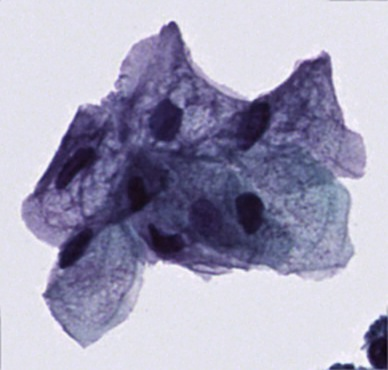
Touching or overlapping cells in a urine cytology slide.
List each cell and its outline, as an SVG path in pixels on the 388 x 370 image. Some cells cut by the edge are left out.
- d="M176 23H169L159 34L139 41L130 49L122 61L114 93L104 101L112 115L114 129L128 149L127 172L142 177L148 185L149 196L152 197L175 173L203 156L214 144L222 142L232 150L246 147L260 137L264 127L252 103L234 90L212 82L204 75L189 53Z": superficial squamous cell
- d="M366 170L364 141L358 133L344 124V116L332 83V62L327 53L301 61L279 88L250 103L230 123L207 138L199 149L202 157L234 165L258 188L276 193H299L315 189L336 177L357 179Z": superficial squamous cell
- d="M107 102L100 105L86 103L78 108L49 169L20 207L26 227L38 239L63 249L78 251L87 246L104 227L130 217L166 179V167L160 158L130 146L124 128Z": superficial squamous cell
- d="M176 187L174 204L184 223L216 249L228 255L277 270L293 271L313 281L341 274L355 262L359 242L350 219L341 177L334 178L324 186L299 193H276L252 184L238 167L210 160L194 169Z": superficial squamous cell
- d="M130 220L154 259L186 275L203 279L236 272L255 273L269 268L216 249L190 229L178 214L174 204L177 185L188 178L194 169L211 159L201 156L175 173L154 197L150 196L143 203H146L145 209Z": superficial squamous cell
- d="M122 186L115 190L99 212L88 217L72 231L60 249V255L44 289V300L50 312L69 336L86 347L128 317L136 305L144 283V269L154 262L151 251L130 221L145 209L146 203L137 205Z": superficial squamous cell
Cells identified: 6 superficial squamous cells.